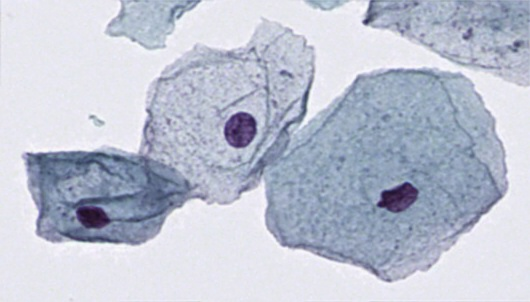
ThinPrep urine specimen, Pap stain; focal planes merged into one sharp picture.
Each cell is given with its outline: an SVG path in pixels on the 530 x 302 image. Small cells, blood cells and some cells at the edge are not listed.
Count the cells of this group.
In this view: 3 superficial squamous cells.
Superficial squamous cell at d="M308 40L281 23L262 21L245 46L223 51L197 45L166 66L147 89L145 101L147 117L141 138V155L147 165L151 189L174 203L199 199L213 205H229L243 193L259 186L266 171L283 159L305 120L307 97L315 76V53Z"
Superficial squamous cell at d="M473 83L459 73L425 67L379 69L356 78L344 94L313 121L285 135L269 156L263 179L268 201L265 225L272 236L283 247L310 251L325 259L363 267L383 281H401L413 273L432 268L440 256L453 247L459 237L470 230L508 189L503 143L495 132V121L477 95Z"
Superficial squamous cell at d="M191 190L182 176L169 166L115 147H103L94 151H31L23 156L29 192L39 211L35 229L40 237L53 243L81 241L141 245L159 233L169 213L191 199Z"